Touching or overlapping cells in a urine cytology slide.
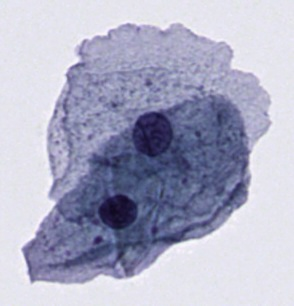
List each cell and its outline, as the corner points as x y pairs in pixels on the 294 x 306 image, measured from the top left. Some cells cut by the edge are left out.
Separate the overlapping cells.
2 superficial squamous cells.
- [181 23 174 23 167 29 126 23 101 37 91 37 78 46 78 62 69 67 64 89 55 103 53 117 47 129 47 153 53 173 53 185 49 189 49 196 57 207 69 216 125 231 141 221 155 221 169 215 191 215 207 210 216 202 230 197 247 180 249 152 271 125 271 98 259 85 255 75 231 68 233 53 229 45 200 37]: superficial squamous cell
- [236 106 219 95 191 99 172 109 146 112 125 133 106 142 84 177 57 201 31 241 23 246 23 257 27 262 29 277 36 283 69 285 87 283 97 275 118 279 133 277 151 266 167 247 181 241 201 238 220 228 233 211 247 201 251 181 248 165 251 142 245 134]: superficial squamous cell